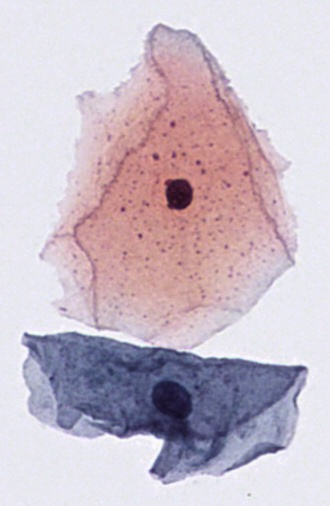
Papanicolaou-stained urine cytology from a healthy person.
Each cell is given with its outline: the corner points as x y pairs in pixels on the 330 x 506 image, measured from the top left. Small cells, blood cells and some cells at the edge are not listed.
- [160 23 149 31 143 56 123 85 108 95 85 91 77 97 83 123 75 143 75 164 67 175 65 194 57 205 58 224 39 255 54 268 63 296 55 303 55 309 63 319 89 325 97 331 132 337 148 345 164 345 178 351 190 351 251 311 276 278 294 266 297 253 297 221 281 189 281 177 286 173 289 161 276 152 266 132 253 127 243 102 233 91 229 79 204 42 186 29 174 29]: superficial squamous epithelial cell
- [23 336 23 343 29 350 25 365 25 378 31 389 29 410 40 420 71 435 97 437 111 433 117 437 130 437 149 433 161 438 164 447 151 467 151 477 159 482 178 483 194 475 225 475 264 455 281 452 288 447 297 431 299 397 309 374 303 365 267 365 225 357 205 359 193 353 165 347 137 347 81 333 27 333]: superficial squamous epithelial cell
2 superficial squamous cells.